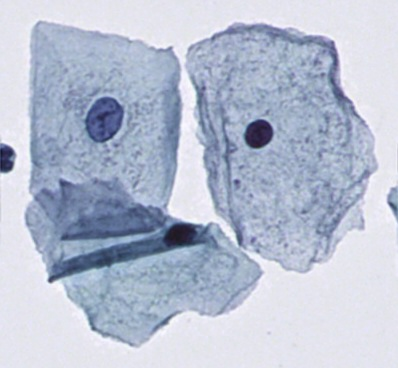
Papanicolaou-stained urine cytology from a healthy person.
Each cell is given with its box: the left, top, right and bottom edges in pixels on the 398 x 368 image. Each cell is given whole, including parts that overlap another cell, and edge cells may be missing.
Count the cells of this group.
Cells identified: 3 superficial squamous cells.
Superficial squamous cells: left=29, top=22, right=183, bottom=240; left=186, top=22, right=377, bottom=274; left=27, top=182, right=261, bottom=348